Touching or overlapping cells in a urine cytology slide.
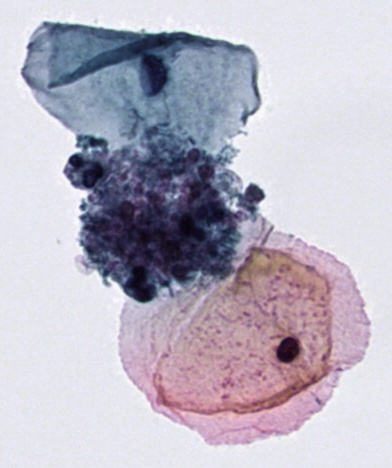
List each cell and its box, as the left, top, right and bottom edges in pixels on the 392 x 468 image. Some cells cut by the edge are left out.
Superficial squamous cells: left=22, top=22, right=262, bottom=188; left=118, top=230, right=372, bottom=446
Cells identified: 2 superficial squamous cells.